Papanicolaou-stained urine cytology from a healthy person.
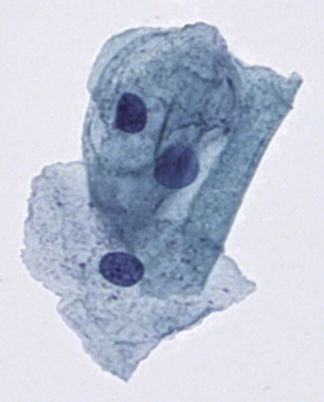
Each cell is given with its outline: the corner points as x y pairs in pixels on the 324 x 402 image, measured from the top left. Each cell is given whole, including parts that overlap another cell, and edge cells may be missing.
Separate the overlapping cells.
Cells identified: 2 superficial squamous cells.
1. Superficial squamous cell: [206 23 167 29 137 27 122 31 104 43 88 81 90 107 82 132 82 165 90 207 109 244 138 263 144 284 160 297 194 293 209 277 216 262 222 257 222 246 261 157 278 125 291 110 302 81 298 73 286 77 268 67 243 65 228 52 217 28]
2. Superficial squamous cell: [32 182 28 215 24 225 22 259 33 276 55 292 60 300 60 317 77 332 88 355 101 368 123 381 129 380 141 360 147 358 162 339 198 325 211 313 228 309 256 289 255 282 240 273 235 260 222 252 222 241 206 231 198 221 188 217 172 219 162 214 162 189 148 174 117 173 102 165 56 163 40 171]